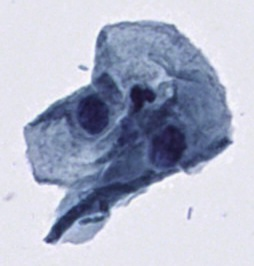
ThinPrep urine specimen, Pap stain; focal planes merged into one sharp picture.
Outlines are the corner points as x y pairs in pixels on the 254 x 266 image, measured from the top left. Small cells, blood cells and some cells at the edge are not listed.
- [104 26 98 33 95 43 93 88 103 101 123 112 117 130 120 153 140 145 146 146 149 153 153 153 157 146 165 145 169 150 169 157 163 167 166 174 180 171 185 175 197 175 233 141 225 87 202 52 170 23 148 20 123 21]: superficial squamous epithelial cell
- [146 117 129 112 120 92 108 83 91 84 58 100 27 123 23 129 28 162 36 181 42 185 59 185 71 191 89 191 99 187 111 169 130 166 142 159 147 135]: superficial squamous epithelial cell
- [163 143 146 134 133 135 121 144 105 164 70 185 54 209 48 241 85 246 121 208 168 178 173 170 173 162]: superficial squamous epithelial cell
In this view: 3 superficial squamous cells.